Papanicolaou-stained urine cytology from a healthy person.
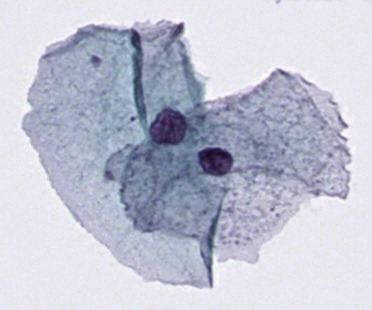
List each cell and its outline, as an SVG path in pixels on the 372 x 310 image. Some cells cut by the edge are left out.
1. Superficial squamous cell: d="M52 43L42 53L38 63V72L28 93L31 111L22 119L23 130L40 156L50 183L74 219L103 242L119 262L134 269L144 280L210 289L214 283L212 265L216 259L214 235L226 193V181L234 166V159L214 141L212 119L204 101L206 85L193 67L183 25L174 21L138 23L131 27L88 25L78 29L68 39Z"
2. Superficial squamous cell: d="M338 103L332 95L308 83L298 73L276 69L252 89L200 103L182 115L163 117L151 125L147 141L117 153L108 164V177L120 209L132 227L140 233L197 243L213 261L256 263L260 257L261 246L279 232L306 202L314 197H347L350 191L348 167L352 155L343 137L346 124Z"
2 superficial squamous cells.